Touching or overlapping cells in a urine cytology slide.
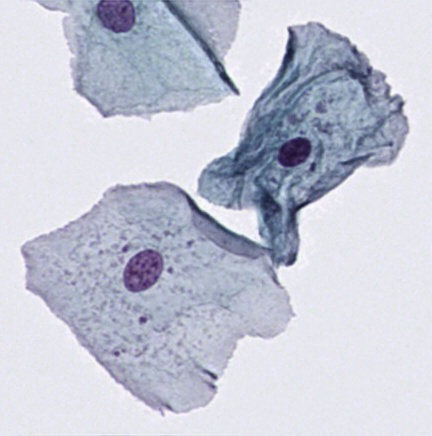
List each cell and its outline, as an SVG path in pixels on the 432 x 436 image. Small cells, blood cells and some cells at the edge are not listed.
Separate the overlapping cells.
2 superficial squamous cells.
Superficial squamous cell at d="M320 22L291 25L288 29L286 53L276 78L269 83L244 121L238 146L229 153L214 158L200 174L196 185L199 196L214 206L232 211H256L264 248L279 268H287L296 262V216L299 210L328 193L356 170L366 166L380 168L393 163L400 154L410 129L404 115V102L390 91L384 74L374 69L367 57L346 36L329 30Z"
Superficial squamous cell at d="M111 186L97 205L70 224L31 239L23 245L20 251L26 264V286L70 326L76 340L127 391L158 411L185 414L212 402L218 392V381L242 336H254L268 340L278 335L292 319V304L288 292L276 274L269 253L200 210L190 194L171 182H138Z"